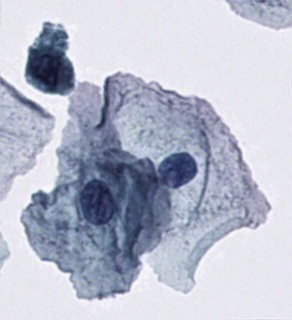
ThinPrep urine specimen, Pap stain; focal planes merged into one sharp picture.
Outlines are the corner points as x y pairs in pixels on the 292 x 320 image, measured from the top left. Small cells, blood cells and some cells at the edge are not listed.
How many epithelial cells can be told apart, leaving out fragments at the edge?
Cells identified: 2 superficial squamous cells.
1. Superficial squamous cell: [112 74 102 89 100 122 86 132 86 148 90 160 102 173 124 176 128 182 124 228 130 248 140 256 150 257 156 276 164 284 180 292 192 292 196 282 194 276 202 256 226 234 240 228 256 228 270 214 270 202 255 184 235 138 211 105 200 98 180 95 156 82 144 82 134 74]
2. Superficial squamous cell: [80 82 68 104 70 118 56 153 56 186 52 191 35 193 29 207 21 212 20 220 35 253 44 260 54 262 69 275 79 298 103 300 127 293 138 279 142 270 142 256 156 246 170 219 170 194 159 180 155 165 148 160 132 156 120 144 120 137 106 112 100 88 89 82]